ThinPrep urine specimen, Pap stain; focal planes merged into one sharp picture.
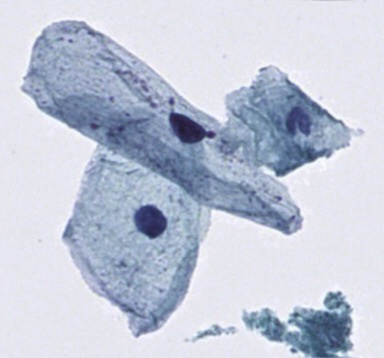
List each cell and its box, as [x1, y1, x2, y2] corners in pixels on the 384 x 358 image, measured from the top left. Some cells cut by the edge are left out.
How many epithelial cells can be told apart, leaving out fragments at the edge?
3 superficial squamous cells.
Superficial squamous cells: [22, 21, 293, 226]; [222, 65, 354, 177]; [62, 125, 216, 335]